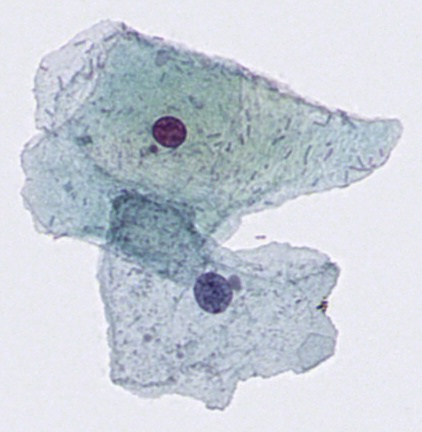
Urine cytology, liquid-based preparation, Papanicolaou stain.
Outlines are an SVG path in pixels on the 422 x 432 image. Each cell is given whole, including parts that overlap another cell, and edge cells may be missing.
- d="M25 209L36 213L38 232L42 235L98 241L119 254L133 258L152 272L185 286L199 287L205 283V267L209 255L231 236L244 215L276 210L309 192L343 188L367 178L385 162L397 142L402 124L389 117L352 114L326 104L315 103L289 88L264 80L241 64L211 57L170 40L136 33L120 22L106 21L51 54L44 62L35 82L38 132L24 142V161L28 171Z": superficial squamous epithelial cell
- d="M117 196L107 241L99 253L95 269L111 352L109 378L115 386L142 398L181 394L198 399L210 410L221 411L230 405L237 385L241 381L253 377L269 378L289 370L299 374L309 372L335 354L337 329L329 314V297L339 278L340 268L323 252L284 242L267 244L253 250H230L201 234L195 226L191 210L180 202L152 198L132 190H125Z": superficial squamous epithelial cell
Cells identified: 2 superficial squamous cells.